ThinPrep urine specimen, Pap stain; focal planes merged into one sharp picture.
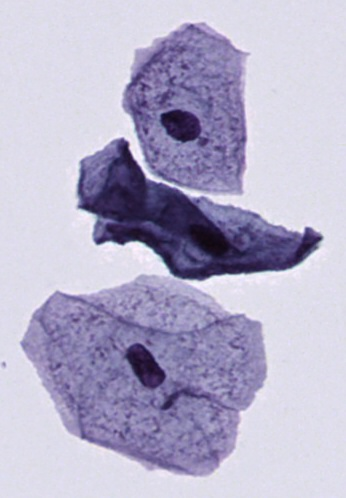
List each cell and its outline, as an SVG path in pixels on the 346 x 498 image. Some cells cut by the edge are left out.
- d="M185 23L150 46L136 50L131 79L123 95V107L135 123L147 167L153 175L190 191L206 195L239 197L243 191V175L247 165V123L243 89L245 53L209 25Z": superficial squamous epithelial cell
- d="M113 139L106 148L87 156L79 164L77 205L83 211L98 217L127 221L137 218L141 213L147 180L143 169L129 150L128 141Z": superficial squamous epithelial cell
- d="M93 229L94 242L101 245H145L161 257L172 274L183 281H205L219 275H248L287 270L310 256L323 239L313 229L293 231L274 225L259 215L238 207L219 205L203 197L190 199L181 191L146 182L127 217L101 218Z": superficial squamous epithelial cell
- d="M51 295L33 314L21 339V346L35 365L69 433L89 443L117 451L147 469H165L185 477L211 475L222 460L233 453L241 413L252 404L267 376L263 329L259 322L251 317L231 315L211 296L175 277L145 275L119 287L104 289L91 295H70L61 292Z": superficial squamous epithelial cell
In this view: 4 superficial squamous cells.